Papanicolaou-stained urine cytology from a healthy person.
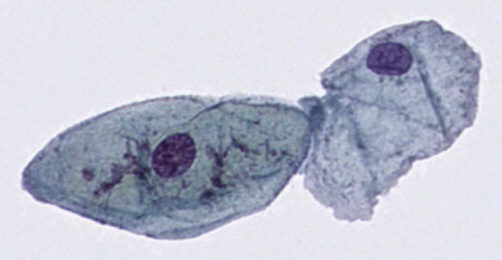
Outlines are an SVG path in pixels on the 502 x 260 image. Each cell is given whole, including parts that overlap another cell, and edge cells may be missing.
- d="M435 20H418L389 26L367 37L321 72L319 82L325 90L322 96H309L299 104L307 119L303 180L307 190L327 206L336 218L345 222H367L375 210L378 198L389 192L416 161L447 150L470 127L477 116L481 58L464 39L453 32H447Z": superficial squamous epithelial cell
- d="M315 127L311 115L304 109L281 98L265 94H229L222 98H152L109 110L61 132L28 164L21 176V184L25 192L43 204H55L99 224L158 240H186L266 209L301 170L313 142Z": superficial squamous epithelial cell
Cells identified: 2 superficial squamous cells.